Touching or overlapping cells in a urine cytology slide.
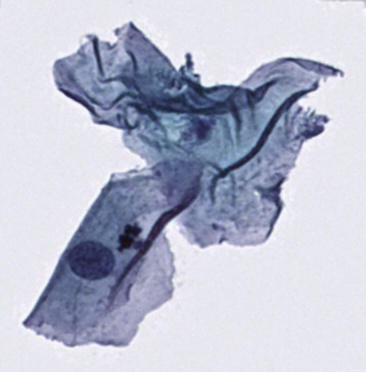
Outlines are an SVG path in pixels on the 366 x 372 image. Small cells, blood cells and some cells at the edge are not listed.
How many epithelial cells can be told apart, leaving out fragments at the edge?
In this view: 2 superficial squamous cells.
- d="M58 59L53 66V79L57 87L67 98L85 106L97 124L115 126L123 132V144L150 165L154 176L174 201L182 217L181 228L184 237L198 246H257L267 240L283 207L281 188L293 170L299 151L307 137L316 135L321 130L317 124H307L299 101L324 80L337 78L342 74L341 68L315 61L280 58L259 66L242 86L209 88L202 84L190 59L186 60L182 69H176L133 24H124L117 29L116 42H105L97 36H88L75 54Z": superficial squamous cell
- d="M200 163L185 158H172L149 168L113 174L73 234L47 287L23 326L67 346H79L90 342L125 348L135 338L145 316L173 295L175 261L165 230L167 225L188 207L200 190L203 176Z": superficial squamous cell